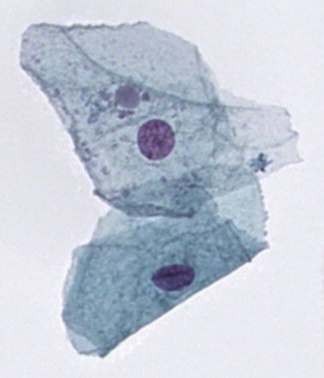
Urine cytology, liquid-based preparation, Papanicolaou stain.
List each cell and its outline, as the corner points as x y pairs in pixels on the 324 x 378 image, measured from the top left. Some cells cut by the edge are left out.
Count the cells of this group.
Cells identified: 2 superficial squamous cells.
1. Superficial squamous epithelial cell: [22 36 21 67 45 92 56 109 61 123 74 141 76 155 82 159 92 179 96 195 124 213 142 219 160 215 190 217 201 211 215 196 241 189 254 182 257 176 272 173 286 165 297 163 300 159 298 137 286 110 220 92 214 76 193 44 174 34 138 21 124 25 71 27 38 23 28 27]
2. Superficial squamous epithelial cell: [254 173 237 165 215 165 186 179 155 179 128 192 114 209 103 214 89 242 72 251 72 267 62 287 62 319 72 347 84 355 104 357 144 326 267 250 268 213 262 189]